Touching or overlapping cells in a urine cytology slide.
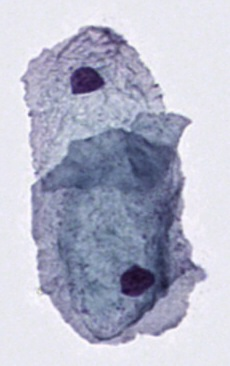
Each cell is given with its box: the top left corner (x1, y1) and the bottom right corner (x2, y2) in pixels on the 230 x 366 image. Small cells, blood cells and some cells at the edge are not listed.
- x1=23, y1=25, x2=189, y2=191: superficial squamous epithelial cell
- x1=31, y1=115, x2=207, y2=345: superficial squamous epithelial cell
2 superficial squamous cells.